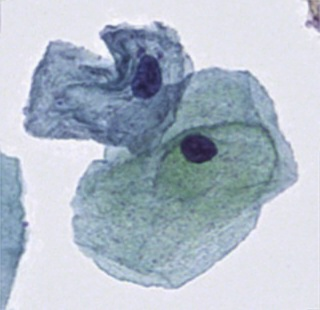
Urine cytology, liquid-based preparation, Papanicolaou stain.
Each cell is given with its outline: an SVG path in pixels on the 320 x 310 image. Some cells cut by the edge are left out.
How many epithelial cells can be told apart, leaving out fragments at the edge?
2 superficial squamous cells.
- d="M176 31L162 23H149L144 27L128 23L108 25L100 32L110 52L108 57L64 41H52L34 71L30 95L22 111L26 133L42 139H91L104 145H125L138 151L160 141L176 127L180 105L194 71L193 63Z": superficial squamous cell
- d="M252 74L216 67L197 71L181 86L168 89L139 106L133 113L132 125L123 138L107 147L100 158L87 166L70 204L72 231L79 250L108 275L145 287L177 289L228 255L253 229L260 207L297 181V163L289 143L280 132L274 103L260 81Z": superficial squamous cell